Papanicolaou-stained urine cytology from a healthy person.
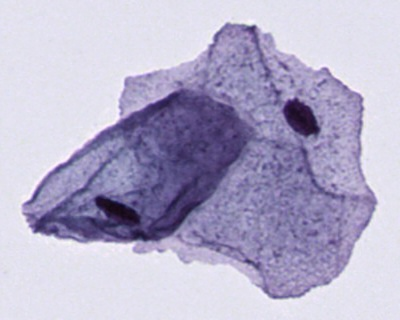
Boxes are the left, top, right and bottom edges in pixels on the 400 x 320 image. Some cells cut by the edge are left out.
1. Superficial squamous epithelial cell: left=118, top=23, right=376, bottom=298
2. Superficial squamous epithelial cell: left=22, top=91, right=252, bottom=244
In this view: 2 superficial squamous cells.